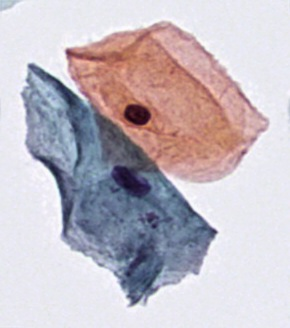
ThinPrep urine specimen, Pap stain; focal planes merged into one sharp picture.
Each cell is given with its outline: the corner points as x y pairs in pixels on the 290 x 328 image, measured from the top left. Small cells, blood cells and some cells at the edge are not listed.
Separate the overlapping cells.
Cells identified: 2 superficial squamous cells.
Superficial squamous epithelial cell at [65 51 67 72 92 108 105 146 117 162 135 170 156 170 183 182 215 182 230 175 239 166 259 134 269 126 269 120 245 97 239 84 212 53 207 52 192 35 171 22 157 22 153 26 109 34 99 41 83 46 71 46]
Superficial squamous epithelial cell at [29 65 27 80 21 92 27 121 25 146 35 160 43 162 53 172 59 186 63 214 61 240 101 267 109 268 122 286 131 306 143 303 159 288 173 286 188 275 199 272 217 230 193 210 185 196 155 168 143 148 121 126 88 105 59 78 37 64]